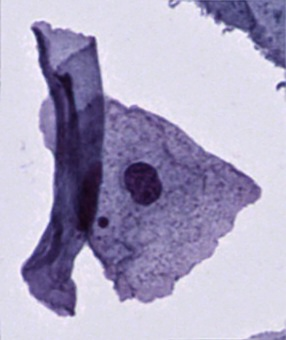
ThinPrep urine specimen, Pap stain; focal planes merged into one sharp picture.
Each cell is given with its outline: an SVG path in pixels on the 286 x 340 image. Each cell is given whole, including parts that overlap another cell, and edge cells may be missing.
1. Superficial squamous epithelial cell: d="M36 23L32 28L41 51L43 78L48 86V93L41 99L40 124L44 143L54 153L56 173L49 225L32 250L22 273L31 293L40 304L51 308L59 316L75 317L79 287L73 282L74 260L86 246L98 219V203L104 180L106 99L101 77L100 42L86 33Z"
2. Superficial squamous epithelial cell: d="M107 98L101 105L99 114L86 123L74 143L58 155L57 171L73 182L71 211L75 226L100 262L105 276L114 284L118 297L121 300L152 302L169 295L181 276L186 275L197 262L213 254L219 238L232 230L236 213L259 199L261 190L248 175L204 151L184 131L161 116L147 110L124 106L113 98Z"
In this view: 2 superficial squamous cells.